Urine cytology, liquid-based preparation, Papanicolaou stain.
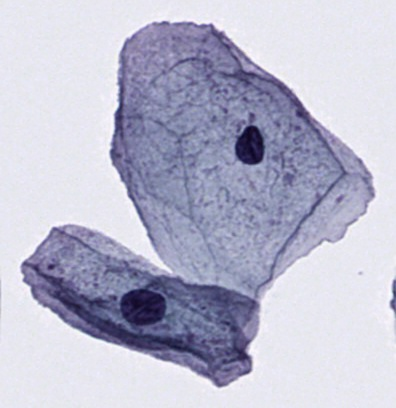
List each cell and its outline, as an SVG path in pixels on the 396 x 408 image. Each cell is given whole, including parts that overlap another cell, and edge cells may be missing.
Superficial squamous cell at d="M149 24L128 38L120 54V102L114 114V136L110 145L111 162L124 181L150 242L169 269L184 282L202 289L217 300L238 296L258 302L291 263L322 241L332 242L344 236L349 225L360 218L374 197L372 177L358 156L314 120L300 100L280 80L253 63L219 29L211 24L192 22Z"
Superficial squamous cell at d="M22 266V278L31 287L37 302L72 328L88 336L185 366L208 378L219 388L249 374L254 368L248 347L258 334L260 308L253 298L219 286L187 282L128 250L106 234L76 224H64L51 229L45 241Z"
2 superficial squamous cells.